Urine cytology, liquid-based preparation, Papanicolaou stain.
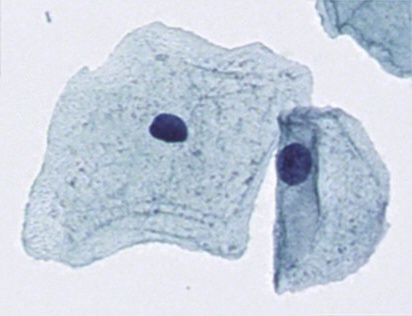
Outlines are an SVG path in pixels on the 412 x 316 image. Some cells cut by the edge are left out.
- d="M310 70L303 64L282 58L259 42L233 49L222 48L186 30L172 28L160 22H153L130 33L103 66L97 70L83 68L75 74L57 100L48 128L46 157L30 190L24 214L22 244L34 259L56 260L69 266H87L123 248L147 242L172 244L196 252H208L227 260L238 259L244 254L248 244V222L257 194L264 184L270 158L277 149L297 141L302 135L314 83Z": superficial squamous epithelial cell
- d="M340 108L304 104L285 111L278 118L280 142L274 158L276 217L272 231V284L276 294H289L310 286L337 282L351 275L366 262L387 232L386 208L390 200L388 170L359 121Z": superficial squamous epithelial cell
Cells identified: 2 superficial squamous cells.